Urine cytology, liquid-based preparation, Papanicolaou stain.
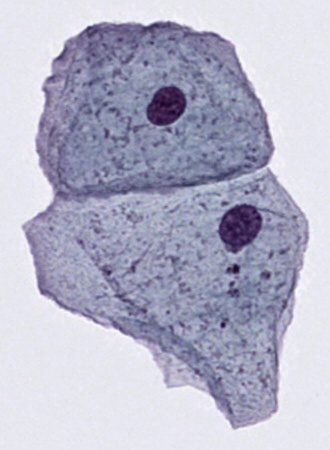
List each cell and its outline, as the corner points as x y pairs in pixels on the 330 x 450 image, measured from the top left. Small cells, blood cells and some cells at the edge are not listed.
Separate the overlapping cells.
Cells identified: 2 superficial squamous cells.
- [233 45 215 33 194 31 173 21 157 21 149 27 138 23 99 23 65 42 62 52 51 67 50 77 43 83 45 105 35 138 39 165 55 189 55 195 59 199 98 199 139 191 159 193 239 177 267 165 273 155 273 141 265 109 242 70]: superficial squamous cell
- [56 192 49 207 23 225 33 255 37 287 40 292 67 311 87 317 99 325 113 327 145 345 163 371 168 387 195 387 207 392 234 428 244 429 269 419 279 405 279 357 285 334 293 318 295 289 309 243 309 223 304 213 287 195 274 174 263 163 241 158 173 177 138 175 128 179 107 179 77 189 61 189]: superficial squamous cell